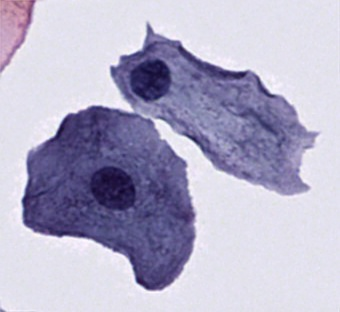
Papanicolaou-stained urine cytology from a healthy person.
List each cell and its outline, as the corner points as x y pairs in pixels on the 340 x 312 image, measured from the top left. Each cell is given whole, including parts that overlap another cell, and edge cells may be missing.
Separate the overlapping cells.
In this view: 2 superficial squamous cells.
- [112 66 110 74 130 108 142 116 164 120 175 131 196 143 207 159 222 172 288 196 308 192 307 185 298 173 298 166 302 155 314 144 316 137 301 124 296 110 279 95 268 92 254 72 236 72 202 62 180 43 164 38 151 28 146 33 142 50 122 56]: superficial squamous cell
- [68 114 55 136 34 146 28 154 28 186 22 201 23 222 34 232 50 236 90 238 111 250 121 252 130 259 139 285 147 290 164 290 182 272 192 253 196 238 196 210 188 190 185 162 161 139 154 122 148 118 106 106 90 106]: superficial squamous cell